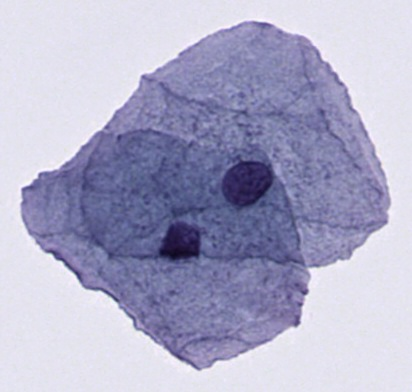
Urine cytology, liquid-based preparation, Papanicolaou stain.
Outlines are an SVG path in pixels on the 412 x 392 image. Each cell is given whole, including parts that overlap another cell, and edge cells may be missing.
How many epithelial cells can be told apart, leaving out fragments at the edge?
Cells identified: 2 superficial squamous cells.
Superficial squamous cell at d="M309 39L285 32L268 22L248 20L196 42L158 71L142 77L136 91L110 119L106 129L78 155V193L74 207V224L77 229L108 254L126 260L184 264L195 260L234 262L248 258H266L317 268L349 259L372 233L386 225L390 194L374 146L366 134L362 118L350 101L348 91Z"
Superficial squamous cell at d="M22 190V219L26 230L42 250L64 262L83 287L102 290L113 297L140 332L177 359L196 369L204 370L219 360H228L242 352H248L300 323L304 298L310 285V274L300 256L296 222L288 196L270 156L260 144L248 137L235 135L221 142L190 144L154 128H135L119 134L106 130L97 133L70 162L58 170L43 172Z"